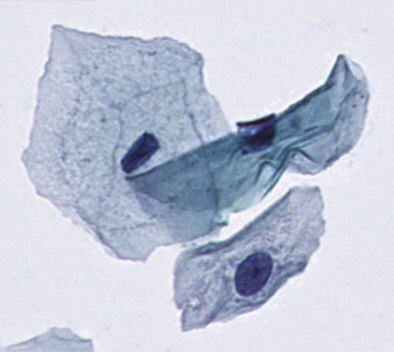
ThinPrep urine specimen, Pap stain; focal planes merged into one sharp picture.
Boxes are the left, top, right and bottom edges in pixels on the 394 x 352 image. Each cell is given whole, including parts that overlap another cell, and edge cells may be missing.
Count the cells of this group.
3 superficial squamous cells.
Superficial squamous cells: left=23, top=26, right=245, bottom=262; left=127, top=54, right=369, bottom=250; left=173, top=186, right=325, bottom=332